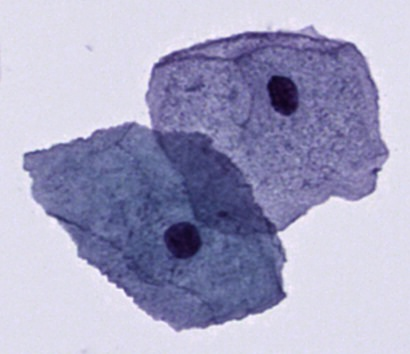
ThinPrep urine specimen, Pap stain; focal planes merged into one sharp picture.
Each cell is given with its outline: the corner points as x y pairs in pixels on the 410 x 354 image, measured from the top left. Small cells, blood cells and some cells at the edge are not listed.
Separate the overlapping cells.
Cells identified: 2 superficial squamous cells.
1. Superficial squamous cell: [355 45 341 39 329 39 313 27 306 27 301 31 250 31 197 43 159 59 151 71 145 103 160 149 182 175 199 217 221 231 245 237 268 237 287 228 304 212 331 197 355 201 374 192 377 173 388 159 389 150 379 128 377 86 365 56]
2. Superficial squamous cell: [23 157 23 167 31 177 31 195 75 241 78 256 123 289 149 317 165 321 175 331 201 329 246 318 275 307 286 297 283 267 287 254 276 230 265 219 253 197 251 187 235 163 203 134 160 133 137 123 124 123 100 129 87 139 75 139 42 151 32 151]